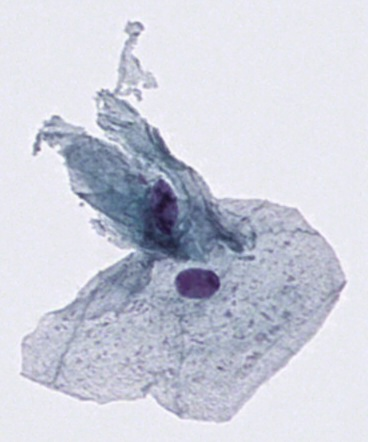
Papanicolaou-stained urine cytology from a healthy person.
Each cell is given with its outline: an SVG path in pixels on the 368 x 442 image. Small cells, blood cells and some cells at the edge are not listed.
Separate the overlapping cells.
2 superficial squamous cells.
Superficial squamous epithelial cell at d="M43 127L40 138L57 147L66 163L73 192L99 212L103 232L114 245L124 249H138L157 257H170L212 265L224 251L247 253L250 247L249 239L224 223L210 190L200 175L177 160L157 130L124 100L106 91L100 92L96 97L98 127L119 145L118 147L59 119H50Z"
Superficial squamous epithelial cell at d="M346 276L334 250L301 213L292 207L264 199L231 197L218 200L210 197L175 199L169 203H160L152 211V227L138 251L124 256L96 274L80 289L78 297L68 307L46 314L39 320L36 328L24 337L20 370L27 379L82 401L108 403L151 397L163 408L183 419L226 423L242 409L264 381L280 371L313 338L340 297Z"